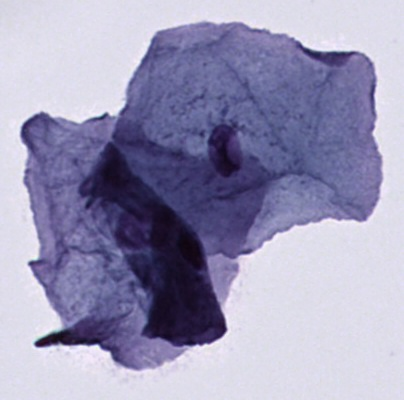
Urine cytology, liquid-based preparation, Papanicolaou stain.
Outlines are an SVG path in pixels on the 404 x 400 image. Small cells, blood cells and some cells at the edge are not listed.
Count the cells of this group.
In this view: 3 superficial squamous cells.
Superficial squamous cell at d="M370 58L358 50L310 49L293 34L253 29L238 20L222 23L200 21L157 28L128 84L127 104L113 140L80 188V194L92 204L123 212V220L117 227L116 236L120 246L128 251L160 250L171 254L223 253L235 259L254 253L282 231L296 225H306L316 220H339L346 224L363 222L374 211L379 201L383 173V155L374 134L377 121L376 75Z"
Superficial squamous cell at d="M34 114L22 130V139L28 150L23 183L31 201L39 250L38 261H30L29 266L47 292L62 325L59 333L38 342V347L65 344L96 345L111 353L126 368L150 367L178 358L212 326L230 298L241 266L244 243L272 177L247 152L234 151L202 160L183 150L156 142L148 129L140 123L118 121L110 114L83 123L42 113Z"
Superficial squamous cell at d="M108 141L81 181L80 191L87 197L86 207L96 202L102 204L106 219L114 230L120 252L145 286L150 301V312L142 321L138 333L160 336L170 346L183 343H210L228 332L227 324L207 272L203 243L173 212L164 198L131 169L119 147L112 143L116 141Z"